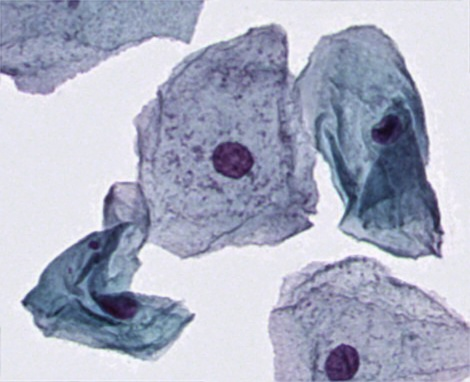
ThinPrep urine specimen, Pap stain; focal planes merged into one sharp picture.
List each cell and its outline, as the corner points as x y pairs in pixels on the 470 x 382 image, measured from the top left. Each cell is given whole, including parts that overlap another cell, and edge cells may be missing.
Superficial squamous epithelial cell at [280 25 272 23 249 29 238 37 209 45 190 54 174 66 168 79 158 89 157 98 147 103 135 118 135 153 139 159 137 182 143 191 147 207 147 234 155 245 178 257 189 259 225 247 276 245 311 226 309 217 319 199 313 176 317 151 303 116 297 81 288 67 287 34]
Superficial squamous epithelial cell at [321 38 295 81 293 106 311 143 327 161 331 184 347 206 339 223 340 231 353 239 365 241 404 259 439 255 443 229 437 199 425 178 425 167 429 161 425 109 404 57 390 36 375 25 352 25]
Superficial squamous epithelial cell at [117 181 109 187 103 201 103 227 62 252 43 271 38 285 23 297 21 305 29 311 37 328 46 337 64 339 92 349 116 351 144 361 157 361 171 349 192 321 193 311 185 304 168 297 143 295 129 290 141 268 141 251 147 243 149 207 138 184 133 181]
Superficial squamous epithelial cell at [283 279 277 305 269 315 268 324 275 357 273 370 278 381 468 380 469 326 461 315 448 307 440 294 406 283 392 275 379 261 361 255 349 255 333 263 314 261]
In this view: 4 superficial squamous cells.